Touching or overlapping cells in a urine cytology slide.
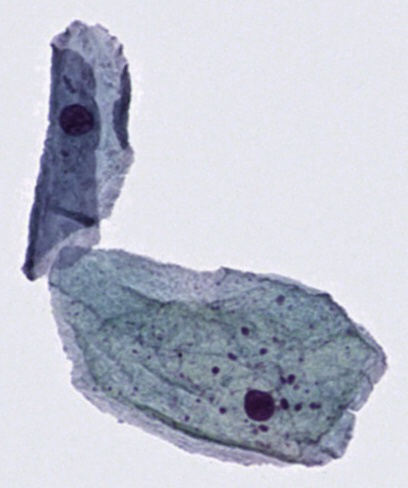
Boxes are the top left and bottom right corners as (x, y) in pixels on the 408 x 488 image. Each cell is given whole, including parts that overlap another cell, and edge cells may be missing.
Superficial squamous cells: (22, 20), (134, 280); (48, 248), (388, 466)
2 superficial squamous cells.